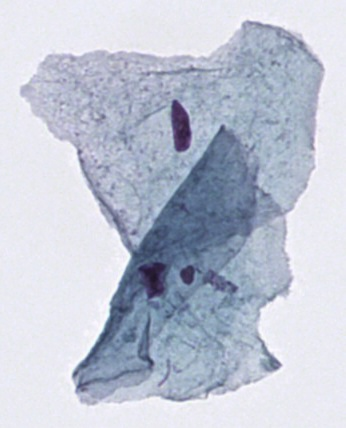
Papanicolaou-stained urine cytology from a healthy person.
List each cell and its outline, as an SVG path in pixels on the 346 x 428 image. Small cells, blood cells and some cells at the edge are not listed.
- d="M297 35L267 23H246L230 43L205 58L133 53L52 55L44 60L32 78L19 89L32 113L45 123L58 141L78 146L88 190L99 200L111 229L122 232V241L152 303L160 302L166 296L168 272L178 255L223 245L235 234L253 232L298 202L307 178L317 169L314 135L326 67Z": superficial squamous epithelial cell
- d="M229 131L214 138L127 265L120 286L111 299L109 319L101 336L73 372V383L79 402L89 406L102 402L121 404L152 396L176 402L201 400L218 394H229L243 385L261 380L281 367L263 343L257 324L261 308L270 301L283 297L291 289L293 274L285 249L287 224L282 210L256 186L251 160Z": superficial squamous epithelial cell
Cells identified: 2 superficial squamous cells.